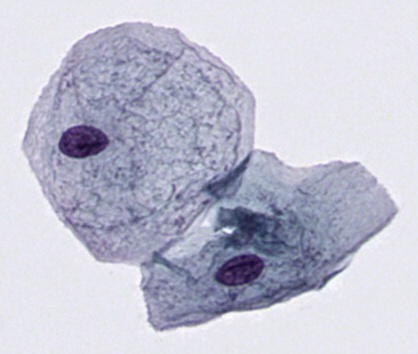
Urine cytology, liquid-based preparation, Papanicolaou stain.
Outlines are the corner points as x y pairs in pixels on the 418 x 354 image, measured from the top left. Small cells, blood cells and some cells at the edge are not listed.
- [121 23 90 33 72 46 35 103 21 149 54 211 92 256 103 263 143 265 151 257 165 251 195 225 215 201 230 194 253 151 255 99 241 79 220 58 188 40 173 27 156 27 151 23]: superficial squamous cell
- [394 200 367 169 354 161 289 167 272 153 263 149 253 150 237 168 209 185 208 192 217 202 209 213 208 223 195 225 169 239 139 267 141 292 145 297 150 326 156 331 195 327 225 313 267 309 275 303 321 288 341 273 353 255 396 216 397 207]: superficial squamous cell
Cells identified: 2 superficial squamous cells.